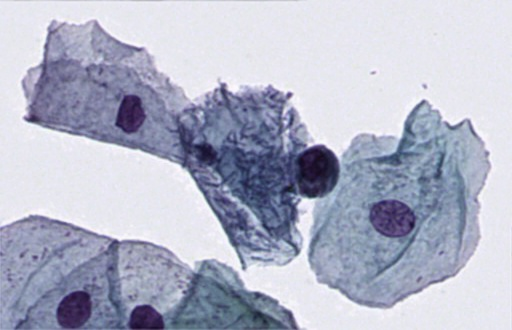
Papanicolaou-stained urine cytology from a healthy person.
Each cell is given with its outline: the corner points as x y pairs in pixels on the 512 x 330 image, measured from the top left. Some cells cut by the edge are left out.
1. Superficial squamous cell: [52 21 46 34 43 61 27 70 22 78 22 90 28 100 24 116 26 121 42 125 46 129 140 150 188 166 200 142 200 116 182 89 157 69 151 54 144 47 116 40 95 21 80 25]
2. Superficial squamous cell: [191 99 178 111 177 131 201 194 222 228 234 257 244 272 246 268 257 265 278 270 290 266 299 259 302 251 300 204 320 178 324 166 324 155 318 139 287 96 264 88 236 89 204 94]
3. Superficial squamous cell: [429 101 420 101 410 111 404 124 404 135 399 139 377 137 370 133 356 135 342 156 340 170 332 186 315 203 308 246 309 265 322 285 344 293 356 304 373 309 390 309 434 283 440 283 460 273 480 243 480 193 490 171 490 155 470 119 448 123]
3 superficial squamous cells.